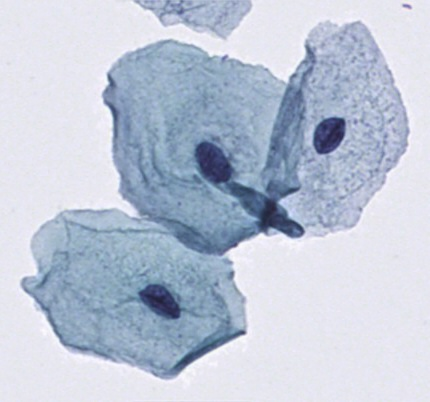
Urine cytology, liquid-based preparation, Papanicolaou stain.
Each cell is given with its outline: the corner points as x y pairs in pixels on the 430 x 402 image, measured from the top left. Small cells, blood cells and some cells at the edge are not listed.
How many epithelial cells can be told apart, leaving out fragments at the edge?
In this view: 3 superficial squamous cells.
1. Superficial squamous epithelial cell: [158 41 132 51 117 61 107 75 109 83 103 91 105 105 112 110 115 119 113 162 121 179 120 195 140 215 165 228 189 249 208 255 225 255 235 245 261 231 271 233 276 229 279 214 275 200 292 190 295 184 297 155 301 147 301 105 288 83 277 79 262 65 242 63 223 55 209 55 199 47 171 39]
2. Superficial squamous epithelial cell: [360 21 340 27 331 21 324 21 312 29 305 41 307 55 287 84 281 109 273 125 261 186 258 191 247 187 234 188 234 193 244 206 255 212 263 220 265 227 274 233 285 233 290 237 323 237 331 232 353 228 358 224 367 202 382 188 387 174 407 150 409 120 403 101 384 57 370 31]
3. Superficial squamous epithelial cell: [31 240 31 251 39 273 35 277 24 279 21 286 33 297 64 347 77 355 133 365 155 377 175 379 194 360 243 336 247 331 245 298 237 289 232 261 223 252 214 249 202 233 183 223 132 217 117 209 69 209 47 221]